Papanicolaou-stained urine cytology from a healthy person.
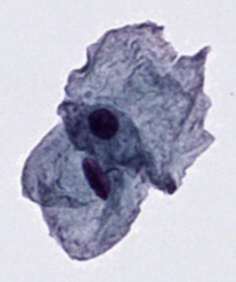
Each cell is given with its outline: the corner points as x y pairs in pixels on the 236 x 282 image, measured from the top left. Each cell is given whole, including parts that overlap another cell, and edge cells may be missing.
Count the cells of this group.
Cells identified: 2 superficial squamous cells.
Superficial squamous epithelial cell at [111 29 89 47 85 66 68 75 68 99 58 106 58 115 78 148 107 167 118 167 141 175 157 190 174 193 183 180 186 169 202 151 212 145 214 139 204 128 204 121 212 106 211 99 204 93 202 86 208 51 204 49 192 55 180 56 165 38 162 27 150 21]
Superficial squamous epithelial cell at [64 101 58 109 62 122 49 130 24 163 22 193 25 198 42 207 42 216 48 232 73 259 87 261 114 247 127 234 138 217 142 202 150 193 148 154 130 117 116 107 105 103 77 105]